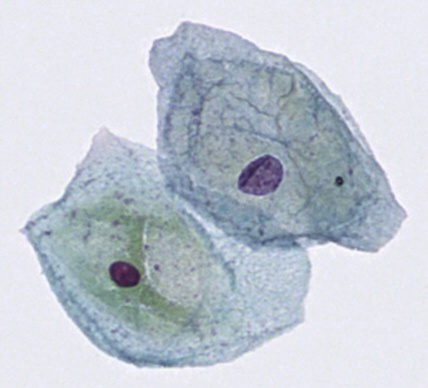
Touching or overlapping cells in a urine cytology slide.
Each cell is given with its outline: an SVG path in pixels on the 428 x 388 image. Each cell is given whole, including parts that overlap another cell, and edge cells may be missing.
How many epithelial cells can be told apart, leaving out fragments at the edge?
2 superficial squamous cells.
- d="M152 44L148 66L158 84L156 150L160 171L173 191L204 222L263 252H290L329 242L351 250L376 252L397 232L406 217L405 209L392 196L386 175L372 156L370 146L348 108L315 73L284 58L282 54L261 50L240 36L194 22L182 23L172 35L159 38Z": superficial squamous epithelial cell
- d="M24 224L22 232L35 250L46 278L66 314L102 352L141 368H189L228 362L284 335L300 325L306 316L304 301L310 288L312 264L304 244L246 202H223L207 196L192 184L174 161L106 129L100 130L93 139L88 154L61 199L37 210Z": superficial squamous epithelial cell